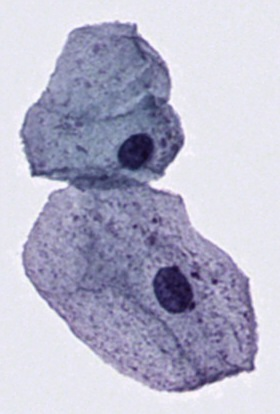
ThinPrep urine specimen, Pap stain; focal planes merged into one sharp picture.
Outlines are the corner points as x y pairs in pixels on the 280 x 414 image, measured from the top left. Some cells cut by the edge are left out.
- [134 24 112 21 76 28 67 37 46 91 29 109 20 129 20 140 33 177 65 181 76 189 149 183 160 179 184 144 184 133 179 115 168 105 172 89 168 67]: superficial squamous cell
- [51 193 24 244 23 269 41 298 68 323 70 331 98 357 123 375 154 390 168 393 191 393 210 383 254 371 258 351 258 324 252 307 250 283 220 247 212 245 197 234 188 219 180 196 172 191 156 189 142 181 105 171 85 171 78 174 70 186]: superficial squamous cell
In this view: 2 superficial squamous cells.